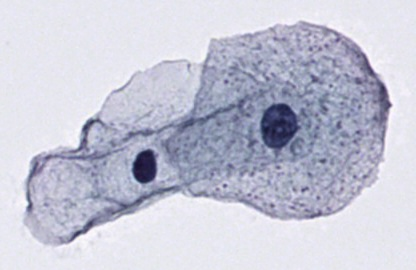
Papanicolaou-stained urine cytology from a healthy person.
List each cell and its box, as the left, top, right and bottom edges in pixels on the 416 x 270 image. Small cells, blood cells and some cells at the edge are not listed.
Superficial squamous cells: left=160, top=21, right=390, bottom=219; left=23, top=61, right=320, bottom=246
In this view: 2 superficial squamous cells.